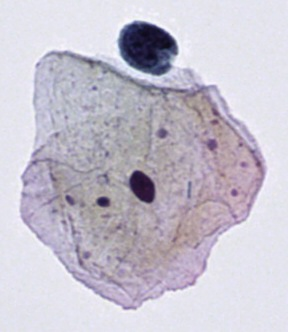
Papanicolaou-stained urine cytology from a healthy person.
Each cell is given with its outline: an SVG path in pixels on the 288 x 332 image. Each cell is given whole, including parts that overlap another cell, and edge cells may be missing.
- d="M126 24L118 36L120 56L132 68L150 76L166 74L178 52V45L173 37L156 25L142 20Z": urothelial cell
- d="M48 53L42 57L34 70L36 134L34 152L22 174L20 214L24 224L53 250L75 279L108 301L118 304L120 308L134 310L168 290L190 287L201 276L221 233L248 218L266 177V164L260 146L248 128L230 113L218 88L202 84L195 72L189 68L170 70L160 81L149 82L134 77L115 60L86 58L66 50Z": superficial squamous cell
In this view: 1 superficial squamous cell and 1 urothelial cell.